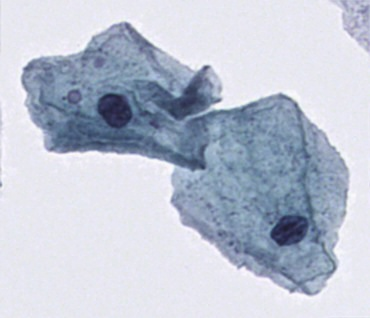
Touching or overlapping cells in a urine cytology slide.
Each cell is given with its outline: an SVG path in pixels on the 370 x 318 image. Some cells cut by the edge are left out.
- d="M24 69L21 85L27 94L25 108L32 122L42 130L43 145L47 151L132 153L191 167H199L202 163L207 133L201 125L203 114L217 105L223 97V87L216 71L211 67H203L198 71L187 68L143 39L129 23H117L103 30L77 55L37 58Z": superficial squamous epithelial cell
- d="M191 120L185 129V150L171 175V203L178 211L182 224L196 230L235 266L260 277H267L292 293L314 297L322 292L325 283L339 268L333 252L339 240V228L345 221L349 189V169L325 133L305 117L300 106L291 97L281 93L265 96L235 109H214Z": superficial squamous epithelial cell
Cells identified: 2 superficial squamous cells.